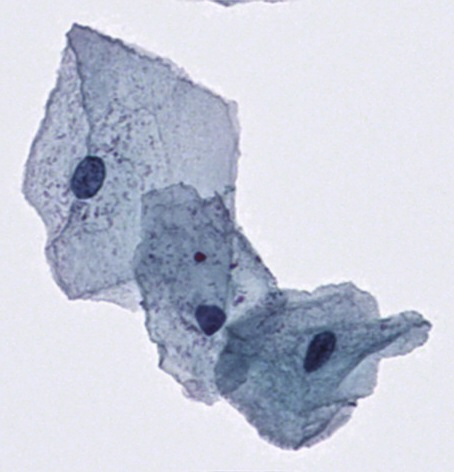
Touching or overlapping cells in a urine cytology slide.
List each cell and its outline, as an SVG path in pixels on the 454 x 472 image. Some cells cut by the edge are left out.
- d="M75 24L67 34V46L61 54L57 81L45 104L43 122L37 130L25 164L21 191L44 220L47 229L45 258L53 280L69 298L104 300L130 310L142 308L150 314H167L174 308L198 270L223 268L230 259L233 242L239 231L235 220V187L239 163L238 106L229 98H223L193 82L173 61L139 46L101 34L89 26Z": superficial squamous cell
- d="M175 184L154 191L143 200V234L135 250L133 271L141 290L145 328L157 348L159 368L179 382L183 394L203 404H215L219 398H228L236 393L248 379L251 368L263 356L269 342L276 337L285 322L287 298L271 270L264 265L235 220L233 204L226 200L206 198L185 184Z": superficial squamous cell
- d="M430 323L417 312H404L383 318L371 294L350 282L325 284L311 292L299 288L275 290L251 310L238 315L230 324L215 366L216 390L241 412L262 439L284 450H302L327 440L353 416L357 400L369 396L377 386L379 361L383 358L407 354L423 346L431 334Z": superficial squamous cell
In this view: 3 superficial squamous cells.